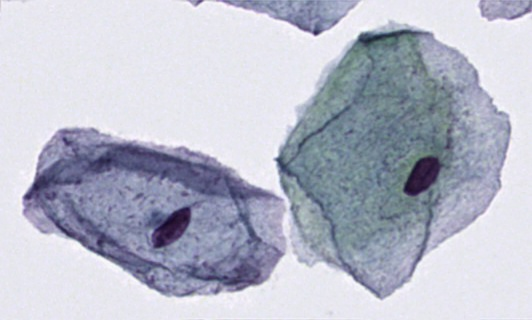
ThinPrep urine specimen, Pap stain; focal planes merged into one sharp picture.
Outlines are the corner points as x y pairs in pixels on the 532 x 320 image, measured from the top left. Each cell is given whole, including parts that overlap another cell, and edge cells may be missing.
1. Superficial squamous cell: [398 22 387 22 376 30 360 35 343 55 325 67 315 94 298 108 296 125 286 136 276 156 282 192 290 205 288 233 296 257 304 266 321 262 340 272 346 272 378 298 386 298 410 279 428 250 465 228 487 209 500 190 500 170 510 140 510 119 494 106 478 82 476 68 463 53 437 41 425 30]
2. Superficial squamous cell: [22 201 23 214 42 233 70 237 94 254 100 254 122 267 148 287 171 298 238 292 254 284 261 284 288 252 288 242 284 236 286 202 282 196 250 185 234 170 202 152 183 146 162 146 151 142 122 140 94 128 63 128 50 138 39 155 36 176]
In this view: 2 superficial squamous cells.